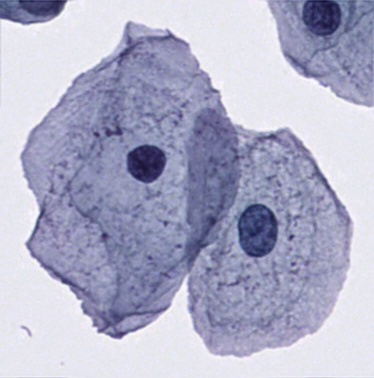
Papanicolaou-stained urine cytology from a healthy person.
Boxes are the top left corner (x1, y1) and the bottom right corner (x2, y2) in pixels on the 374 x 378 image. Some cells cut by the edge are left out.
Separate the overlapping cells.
3 superficial squamous cells.
- x1=269, y1=0, x2=373, y2=107: superficial squamous cell
- x1=21, y1=21, x2=239, y2=339: superficial squamous cell
- x1=187, y1=105, x2=353, y2=357: superficial squamous cell